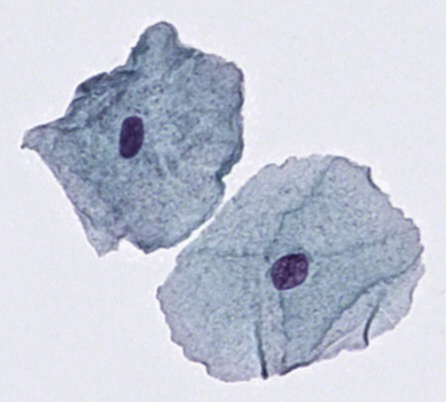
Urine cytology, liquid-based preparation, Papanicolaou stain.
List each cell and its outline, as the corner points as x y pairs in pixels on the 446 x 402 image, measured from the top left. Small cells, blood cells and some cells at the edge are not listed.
- [167 21 145 29 123 67 117 67 106 75 95 75 78 86 63 117 29 129 23 137 24 147 39 153 73 203 89 243 101 255 109 255 123 239 144 253 171 247 187 239 216 212 225 198 223 178 243 155 241 110 245 101 245 79 240 68 223 57 201 53 193 47 183 45 178 39 174 26]: superficial squamous cell
- [367 166 336 155 291 157 278 165 265 165 228 200 196 240 181 251 174 269 155 295 173 341 182 348 188 360 205 366 211 376 229 383 249 381 255 377 275 377 301 366 333 358 343 351 367 349 374 337 393 329 411 308 413 289 424 273 421 261 421 234 418 226 393 207 388 196 373 183]: superficial squamous cell
Cells identified: 2 superficial squamous cells.